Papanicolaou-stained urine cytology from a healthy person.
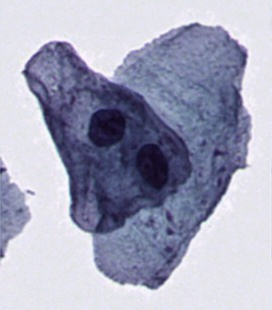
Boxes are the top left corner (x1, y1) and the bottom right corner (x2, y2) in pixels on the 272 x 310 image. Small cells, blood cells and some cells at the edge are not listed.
Superficial squamous cells: x1=24, y1=41, x2=192, y2=233; x1=93, y1=22, x2=253, y2=290
2 superficial squamous cells.